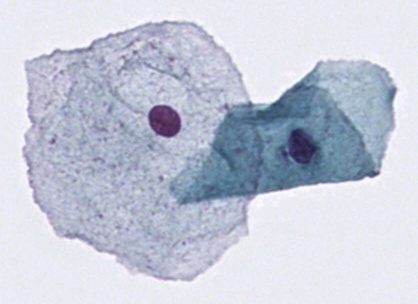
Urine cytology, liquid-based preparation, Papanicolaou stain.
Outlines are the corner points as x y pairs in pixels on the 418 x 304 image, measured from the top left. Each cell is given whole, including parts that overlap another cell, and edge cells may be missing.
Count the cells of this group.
Cells identified: 2 superficial squamous cells.
1. Superficial squamous cell: [389 73 364 60 329 59 318 62 275 103 234 105 222 119 213 143 194 151 186 168 175 179 173 191 176 199 181 203 194 203 231 196 271 196 294 188 321 187 376 178 381 173 395 128 394 103 397 93]
2. Superficial squamous cell: [27 61 27 114 32 124 25 134 23 158 27 162 27 178 33 198 47 214 57 235 81 240 99 252 113 254 131 273 179 282 191 282 216 263 227 248 246 236 249 202 263 187 265 148 259 130 261 110 250 102 243 78 231 57 201 26 191 22 149 22 133 30 103 36 80 50 56 50]